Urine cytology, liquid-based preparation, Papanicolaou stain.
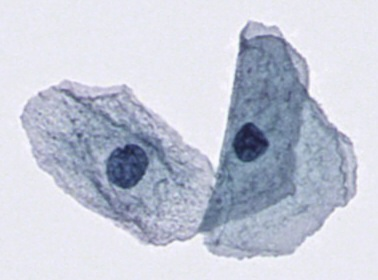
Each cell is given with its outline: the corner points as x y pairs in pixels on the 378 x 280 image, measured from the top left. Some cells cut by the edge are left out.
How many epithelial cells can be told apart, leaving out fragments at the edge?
In this view: 2 superficial squamous cells.
- [26 104 21 115 21 124 29 136 33 158 39 167 55 180 63 192 91 211 109 218 141 243 167 246 209 232 230 219 243 201 242 193 220 178 207 156 187 145 161 116 141 104 128 86 116 84 102 88 63 80 39 92]: superficial squamous epithelial cell
- [274 26 251 28 241 35 221 160 201 224 207 250 218 256 241 260 254 256 286 256 317 232 332 211 349 204 357 193 355 148 348 137 332 125 320 105 310 98 309 65]: superficial squamous epithelial cell